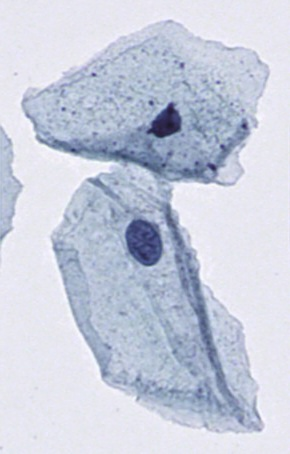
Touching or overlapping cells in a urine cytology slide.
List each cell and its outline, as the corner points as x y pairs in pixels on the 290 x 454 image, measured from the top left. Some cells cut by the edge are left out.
1. Superficial squamous cell: [23 96 23 113 31 119 38 141 55 151 90 161 142 166 168 183 217 183 231 186 243 175 239 152 257 127 257 101 267 85 269 71 260 58 249 49 227 47 216 41 197 39 177 22 163 21 147 26 137 33 119 37 82 66 67 71 53 85 33 87]
2. Superficial squamous cell: [119 157 111 169 82 182 51 234 51 246 71 311 83 339 99 362 101 377 108 386 121 390 167 421 214 433 261 431 263 422 255 403 257 383 251 375 243 327 213 297 199 275 199 259 191 244 191 237 171 203 173 189 169 174 151 157]
In this view: 2 superficial squamous cells.